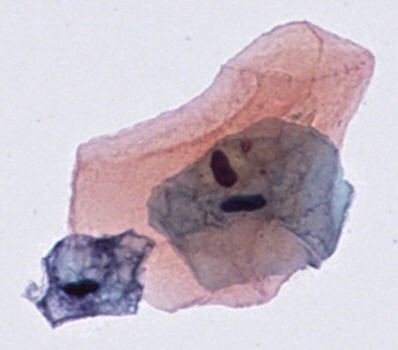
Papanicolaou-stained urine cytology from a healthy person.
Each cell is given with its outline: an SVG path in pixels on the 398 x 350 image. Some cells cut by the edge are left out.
1. Superficial squamous epithelial cell: d="M369 50L309 21H292L267 31L228 60L208 90L181 109L167 111L155 119L122 129L119 133L97 137L81 144L75 153V165L71 174L67 227L73 235L87 240L96 249L123 254L148 304L170 313L189 305L222 303L235 291L260 289L286 278L295 257L291 236L303 243L305 263L316 267L329 257L337 245L347 210L345 202L337 194V188L343 180L339 150L347 126L359 109L373 77L375 58Z"
2. Superficial squamous epithelial cell: d="M325 136L301 125L268 119L218 142L215 147L156 185L148 199L147 221L164 240L175 260L197 284L203 294V303L236 309L257 307L268 302L289 275L305 267H318L335 251L347 211L351 207L353 187L343 178L338 149Z"
3. Superficial squamous epithelial cell: d="M48 252L43 260L47 287L36 293L34 301L51 327L95 315H133L139 308L143 294V269L151 249V238L145 235H67Z"
Cells identified: 3 superficial squamous cells.